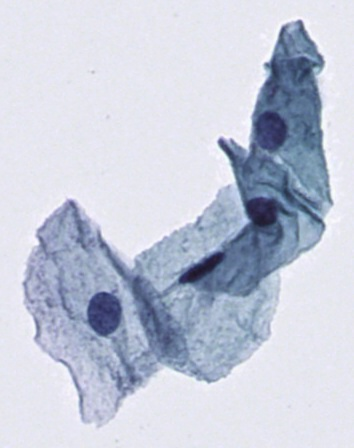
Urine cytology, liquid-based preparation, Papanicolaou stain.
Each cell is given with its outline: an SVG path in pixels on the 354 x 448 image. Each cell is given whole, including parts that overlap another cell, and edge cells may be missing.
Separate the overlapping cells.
In this view: 4 superficial squamous cells.
- d="M299 18L283 23L272 54L267 60L266 79L261 83L256 98L254 149L244 165L243 175L248 183L272 187L280 191L289 203L323 220L334 208V196L328 180L326 138L322 129L323 102L317 82L325 70V58L304 21Z": superficial squamous epithelial cell
- d="M222 137L217 142L233 165L243 196L247 224L216 254L190 267L189 280L195 289L203 292L227 293L235 298H244L254 293L261 280L276 268L311 250L324 234L325 224L317 207L297 189L285 166L269 158L255 145H244L241 141Z": superficial squamous epithelial cell
- d="M243 176H236L217 189L213 201L194 223L163 236L153 246L139 251L135 256V271L131 282L138 316L159 364L211 384L221 382L236 365L267 341L269 327L280 307L282 297L277 280L280 224L270 209L257 199L250 182Z": superficial squamous epithelial cell
- d="M67 200L37 230L39 244L33 248L27 260L23 278L25 307L35 320L37 346L71 371L79 395V413L82 420L91 426H103L117 414L125 398L147 385L163 366H169L181 358L183 339L154 285L106 242L97 224L78 203Z": superficial squamous epithelial cell